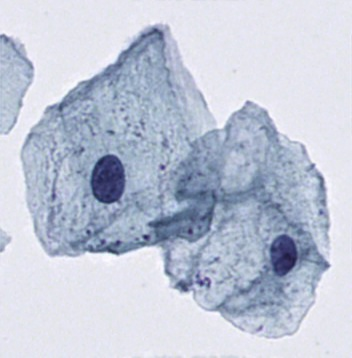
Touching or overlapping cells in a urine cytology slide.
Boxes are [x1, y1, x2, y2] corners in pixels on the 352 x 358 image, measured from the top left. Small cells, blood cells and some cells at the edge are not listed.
1. Superficial squamous epithelial cell: [21, 23, 228, 257]
2. Superficial squamous epithelial cell: [154, 102, 330, 339]
Cells identified: 2 superficial squamous cells.